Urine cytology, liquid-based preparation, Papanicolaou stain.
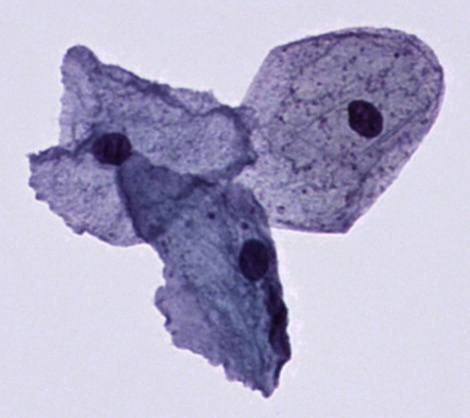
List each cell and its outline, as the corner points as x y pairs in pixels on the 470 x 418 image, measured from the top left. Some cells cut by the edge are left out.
Superficial squamous epithelial cell at [437 55 414 36 385 27 349 27 295 40 271 49 246 91 241 105 234 110 235 125 241 139 238 160 224 171 204 176 201 183 221 187 232 210 259 229 344 234 373 207 381 193 397 178 435 123 445 93 445 76]
Superficial squamous epithelial cell at [76 45 65 53 61 64 61 143 56 147 28 156 31 169 29 186 35 197 51 207 73 232 93 235 103 242 120 247 128 247 141 241 151 243 194 200 210 190 227 185 251 163 253 145 249 123 239 109 219 103 210 91 153 83 117 65 107 65 98 60 89 48]
Superficial squamous epithelial cell at [129 162 122 168 119 178 121 197 140 237 154 246 163 260 165 284 155 293 153 303 165 317 165 326 172 342 181 349 197 352 214 365 221 365 229 381 249 387 264 397 271 397 279 385 279 374 291 357 291 340 287 331 289 307 279 277 279 255 265 209 247 187 234 181 223 181 211 175 183 175 144 159]
Cells identified: 3 superficial squamous cells.